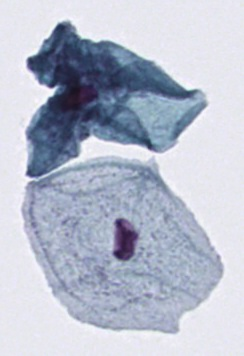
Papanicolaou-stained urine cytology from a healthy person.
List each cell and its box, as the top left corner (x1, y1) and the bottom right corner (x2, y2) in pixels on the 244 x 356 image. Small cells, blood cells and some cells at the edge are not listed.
Superficial squamous cells: x1=26, y1=22, x2=208, y2=178; x1=22, y1=156, x2=224, y2=334
2 superficial squamous cells.